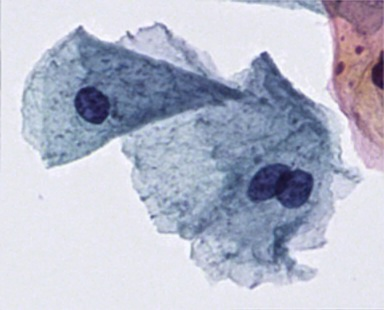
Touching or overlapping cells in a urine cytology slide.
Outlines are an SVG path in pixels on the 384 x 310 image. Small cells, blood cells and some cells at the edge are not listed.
- d="M247 91L221 76L211 56L161 23H149L117 44L96 38L75 25L42 59L19 96L21 137L37 153L43 169L51 170L93 153L124 132L203 109L238 104L243 98L246 99Z": superficial squamous epithelial cell
- d="M266 53H260L249 68L226 83L186 75L176 76L154 95L137 128L122 139V150L132 163V185L145 203L155 228L162 233L190 240L192 243V261L214 283L228 279L245 287L288 285L313 278L315 271L306 265H300L294 255L304 251H315L326 244V227L334 212V201L346 197L362 179L359 170L346 169L342 164V147L338 137L340 123L335 115L300 93L281 74L272 57Z": superficial squamous epithelial cell
Cells identified: 2 superficial squamous cells.